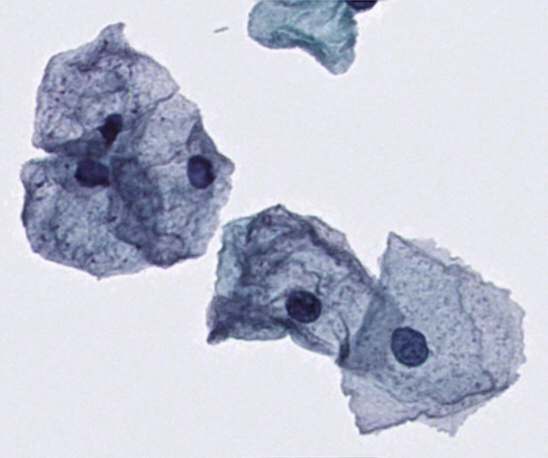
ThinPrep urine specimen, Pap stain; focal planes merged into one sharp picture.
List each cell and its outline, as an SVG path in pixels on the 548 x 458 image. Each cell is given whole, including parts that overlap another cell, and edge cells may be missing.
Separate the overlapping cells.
Cells identified: 5 superficial squamous cells.
Superficial squamous cell at d="M121 23L104 27L92 42L72 51H62L49 60L36 94V117L32 143L36 149L77 165H101L110 176L112 161L116 156L122 155L136 160L138 146L157 107L178 92V85L160 63L127 44L126 30Z"
Superficial squamous cell at d="M177 90L160 98L143 113L132 117L111 141L106 152L108 188L112 202V229L120 240L137 250L147 265L171 267L180 261L201 257L206 253L208 243L219 227L220 215L230 196L235 173L234 163L219 152L205 131L196 105Z"
Superficial squamous cell at d="M93 131L61 144L42 159H31L23 164L20 178L26 193L22 207V224L34 252L50 261L73 266L94 277L105 279L123 273H136L146 265H151L160 234L162 199L148 169L141 164L132 149L116 147L105 134Z"
Superficial squamous cell at d="M227 222L220 234L222 247L216 259L214 295L206 310L210 344L221 343L226 339L272 341L288 337L303 349L328 355L342 371H373L389 361L390 342L400 323V313L356 257L342 231L314 216L296 215L282 205H272L258 214Z"
Superficial squamous cell at d="M399 237L393 246L384 251L380 259V282L374 287L362 320L346 339L336 357V363L342 371L340 387L348 397L356 426L365 435L403 423H420L446 435H454L472 413L504 393L517 381L520 365L524 362V309L504 288L486 282L474 269L453 259L434 244L424 239Z"